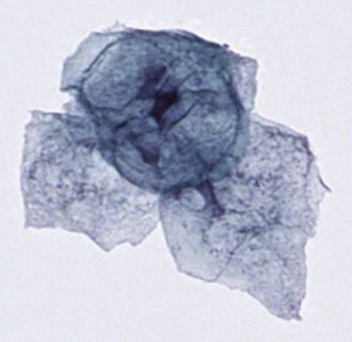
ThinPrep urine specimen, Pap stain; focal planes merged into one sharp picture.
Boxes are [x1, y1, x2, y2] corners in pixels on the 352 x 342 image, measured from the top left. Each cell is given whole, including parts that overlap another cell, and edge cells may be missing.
Superficial squamous cells: [60, 29, 258, 197]; [158, 113, 328, 321]
Cells identified: 2 superficial squamous cells.